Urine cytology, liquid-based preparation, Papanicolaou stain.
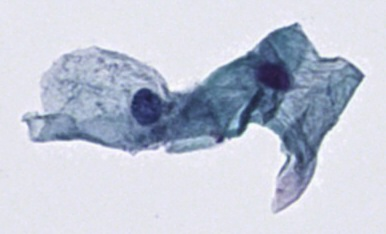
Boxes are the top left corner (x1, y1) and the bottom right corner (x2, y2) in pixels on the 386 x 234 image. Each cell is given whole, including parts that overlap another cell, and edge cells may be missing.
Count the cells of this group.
Cells identified: 2 superficial squamous cells.
1. Superficial squamous epithelial cell: x1=23, y1=47, x2=225, y2=153
2. Superficial squamous epithelial cell: x1=169, y1=25, x2=363, y2=213